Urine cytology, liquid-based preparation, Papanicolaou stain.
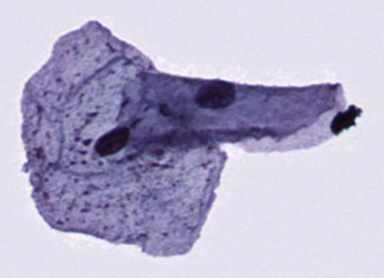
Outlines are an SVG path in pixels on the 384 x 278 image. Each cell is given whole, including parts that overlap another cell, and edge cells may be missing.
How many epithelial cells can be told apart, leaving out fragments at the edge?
Cells identified: 2 superficial squamous cells.
Superficial squamous cell at d="M118 112L121 126L133 143L150 155L221 143H233L256 153L292 151L313 147L347 130L350 125L346 115L344 89L338 83H320L306 87H264L232 81L186 79L160 73L150 67L129 80L123 90Z"
Superficial squamous cell at d="M84 23L80 29L56 41L49 60L33 74L23 91L22 139L26 149V171L32 182V199L44 221L58 231L84 233L120 245H136L153 257L184 255L199 239L205 219L214 205L226 155L212 137L188 124L182 101L174 88L154 70L142 51L122 42L97 21Z"